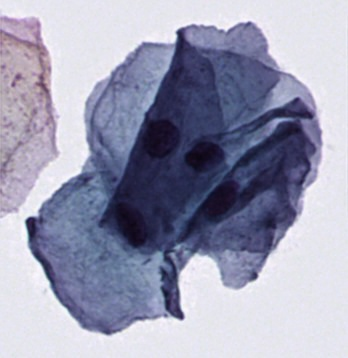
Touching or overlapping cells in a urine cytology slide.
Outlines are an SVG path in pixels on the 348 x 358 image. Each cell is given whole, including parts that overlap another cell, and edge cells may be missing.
- d="M157 40L144 44L129 54L91 93L86 104L85 127L101 175L125 215L135 223L145 226L184 228L202 214L231 162V135L215 73L207 57L190 45L178 41Z": superficial squamous epithelial cell
- d="M253 21L243 22L232 31H218L198 24L178 27L175 32L176 49L173 60L99 223L100 228L136 251L205 252L214 260L224 286L230 290H241L255 280L256 273L272 253L275 244H278L290 223L301 214L305 194L317 178L322 149L321 113L317 98L306 85L280 71L260 25Z": superficial squamous epithelial cell
- d="M28 219L27 237L32 248L46 266L65 305L89 328L110 334L135 327L141 320L149 318L164 319L175 315H188L181 297V283L195 262L194 243L182 222L159 194L145 182L129 174L108 169L80 175L56 188L39 211Z": superficial squamous epithelial cell
Cells identified: 3 superficial squamous cells.